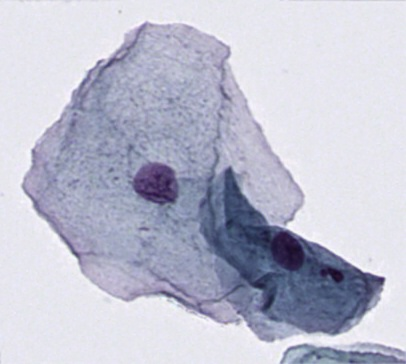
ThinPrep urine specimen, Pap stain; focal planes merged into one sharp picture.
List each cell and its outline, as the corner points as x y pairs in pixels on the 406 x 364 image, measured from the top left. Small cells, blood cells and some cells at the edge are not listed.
Superficial squamous epithelial cell at [142 24 129 30 123 44 111 56 88 71 59 120 38 140 31 152 32 163 27 176 23 178 23 189 33 202 36 213 55 230 76 256 83 274 102 290 121 300 133 300 141 296 171 298 193 313 224 324 236 324 246 317 267 280 272 230 293 220 303 206 305 196 279 158 273 154 252 118 245 96 229 68 230 50 224 43 183 24]
Superficial squamous epithelial cell at [222 175 215 182 211 198 203 209 201 224 211 248 236 270 241 278 230 288 229 298 249 328 264 342 282 342 297 334 338 336 356 327 378 303 384 280 375 274 362 272 319 244 289 230 271 226 254 207 236 175 231 172]
Cells identified: 2 superficial squamous cells.